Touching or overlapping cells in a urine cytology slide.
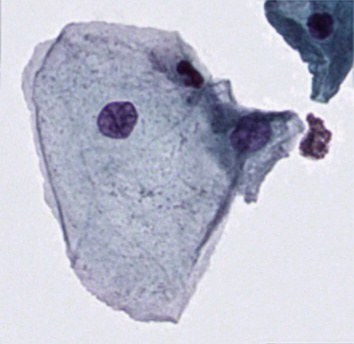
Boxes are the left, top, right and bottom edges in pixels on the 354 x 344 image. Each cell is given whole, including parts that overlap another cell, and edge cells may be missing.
- left=263, top=0, right=353, bottom=104: superficial squamous epithelial cell
- left=21, top=20, right=243, bottom=322: superficial squamous epithelial cell
- left=199, top=79, right=304, bottom=205: superficial squamous epithelial cell
Cells identified: 3 superficial squamous cells.